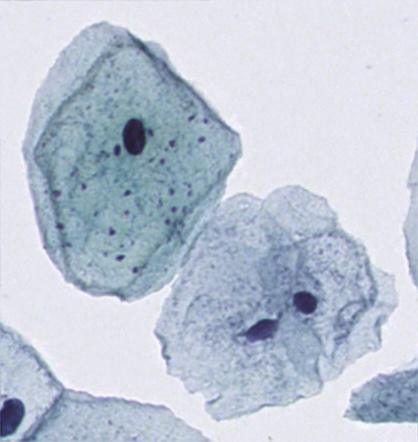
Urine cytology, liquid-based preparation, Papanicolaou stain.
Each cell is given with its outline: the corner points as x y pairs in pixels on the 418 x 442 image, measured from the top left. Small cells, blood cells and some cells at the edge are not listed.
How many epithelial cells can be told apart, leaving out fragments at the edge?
3 superficial squamous cells.
1. Superficial squamous cell: [96 23 77 35 60 55 38 89 23 142 23 156 27 163 27 180 35 205 41 241 55 267 71 285 85 294 137 301 149 293 157 292 172 279 202 225 223 197 227 179 239 161 243 145 238 134 215 113 203 95 178 75 161 46 141 41 123 28 110 23]
2. Superficial squamous cell: [345 228 328 228 310 238 275 247 256 262 262 298 291 358 308 381 320 385 321 370 351 337 359 320 368 313 377 294 376 274 370 252 358 234]
3. Superficial squamous cell: [299 185 279 187 260 201 253 194 236 193 216 206 201 224 177 279 168 293 163 311 155 323 155 334 161 345 167 371 183 381 191 392 203 395 206 411 217 421 230 421 265 407 284 407 319 395 325 383 339 375 356 358 356 355 351 354 358 344 379 339 382 325 395 306 393 279 372 266 364 249 358 244 349 248 345 265 341 270 333 271 327 276 322 274 318 266 318 251 326 240 338 232 337 216 325 199]